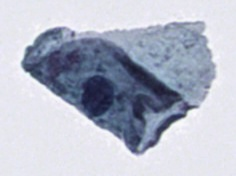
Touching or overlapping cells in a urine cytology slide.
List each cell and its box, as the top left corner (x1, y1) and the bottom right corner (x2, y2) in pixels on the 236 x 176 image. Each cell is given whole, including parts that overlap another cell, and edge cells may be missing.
Superficial squamous epithelial cell at x1=78, y1=20, x2=218, y2=156
Superficial squamous epithelial cell at x1=21, y1=26, x2=195, y2=153
2 superficial squamous cells.